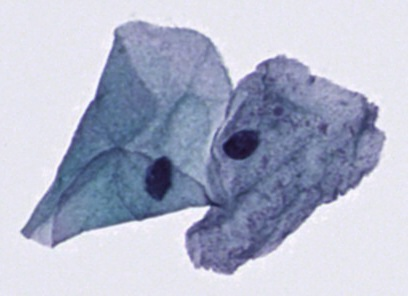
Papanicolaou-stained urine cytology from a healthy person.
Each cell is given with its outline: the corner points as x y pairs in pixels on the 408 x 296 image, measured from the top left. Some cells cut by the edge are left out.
Superficial squamous cell at [206 36 190 28 154 26 141 20 127 22 115 30 114 44 98 82 96 96 79 122 50 189 22 228 24 237 41 244 56 246 82 232 123 222 146 220 152 216 190 208 203 208 214 203 212 184 216 175 216 162 210 142 215 131 228 117 234 88 218 48]
Superficial squamous cell at [377 108 360 93 314 76 302 62 284 56 266 60 255 72 238 82 230 98 228 117 215 134 210 148 210 160 206 169 206 191 210 208 188 228 184 239 188 256 194 266 199 270 210 270 230 276 250 259 269 254 278 248 284 238 315 211 316 206 332 202 359 185 377 165 386 140 384 132 376 126]
In this view: 2 superficial squamous cells.